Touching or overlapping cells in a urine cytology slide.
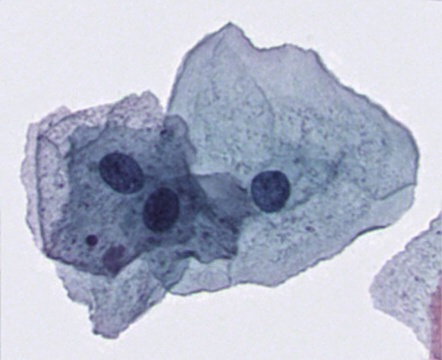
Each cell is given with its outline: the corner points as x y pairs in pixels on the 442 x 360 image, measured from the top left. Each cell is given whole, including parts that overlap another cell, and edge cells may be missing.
1. Superficial squamous epithelial cell: [415 138 392 114 367 101 356 91 348 89 327 71 314 52 282 46 256 47 239 26 227 24 194 44 177 62 172 91 166 103 162 132 156 142 154 158 144 175 142 192 136 203 120 212 120 218 150 269 172 296 187 293 211 294 241 285 271 289 343 250 357 238 371 232 387 230 412 209 417 170]
2. Superficial squamous epithelial cell: [155 93 147 93 141 97 130 95 120 104 92 106 81 111 63 105 31 124 26 137 26 158 21 164 20 177 27 191 28 227 36 247 44 256 65 261 78 270 111 279 138 256 159 248 179 246 194 238 196 218 206 198 191 171 196 161 196 152 188 138 185 119 179 115 163 114]
3. Superficial squamous epithelial cell: [183 124 168 125 160 130 127 131 82 127 75 129 68 136 68 196 52 228 49 251 52 262 63 274 68 297 89 306 91 328 99 337 114 340 144 311 160 302 188 271 188 260 194 259 200 263 232 260 237 253 241 223 244 218 256 212 248 193 233 176 223 173 226 176 213 178 197 175 192 171]
3 superficial squamous cells.